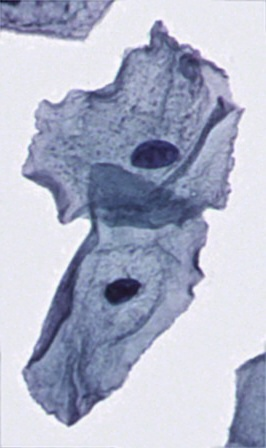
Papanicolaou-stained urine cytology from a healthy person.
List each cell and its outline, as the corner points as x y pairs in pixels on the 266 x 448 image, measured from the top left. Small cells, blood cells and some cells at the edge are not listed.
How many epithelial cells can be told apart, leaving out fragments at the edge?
In this view: 2 superficial squamous cells.
- [162 22 152 26 147 46 128 49 113 83 93 92 73 90 58 104 45 100 37 107 37 132 29 144 29 155 21 172 27 180 41 185 53 194 57 216 63 224 91 216 97 224 113 228 162 228 167 224 197 218 206 208 223 208 229 200 229 178 235 165 233 151 243 110 231 99 229 79 224 70 205 59 195 47 174 41]: superficial squamous epithelial cell
- [117 164 100 164 91 171 89 214 93 218 93 227 77 248 63 274 51 308 45 316 33 354 23 369 24 381 33 400 45 412 68 426 79 422 94 405 123 386 135 362 190 306 195 286 205 277 197 259 209 230 200 209 166 190 156 188]: superficial squamous epithelial cell